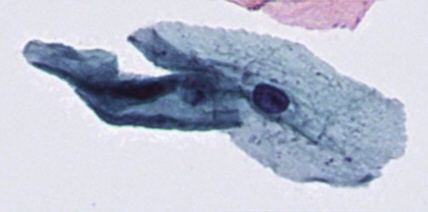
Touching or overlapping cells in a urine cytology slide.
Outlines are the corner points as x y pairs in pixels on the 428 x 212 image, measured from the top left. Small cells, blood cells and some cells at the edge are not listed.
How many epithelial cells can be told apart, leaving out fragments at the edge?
2 superficial squamous cells.
1. Superficial squamous epithelial cell: [22 46 24 59 38 74 78 90 92 112 106 124 158 129 247 127 244 126 247 119 244 94 216 71 118 75 119 63 115 55 109 51 76 49 46 39 33 39]
2. Superficial squamous epithelial cell: [130 34 133 45 155 66 172 72 193 103 210 110 216 128 226 130 239 148 278 175 297 182 324 182 336 188 364 188 377 179 386 163 400 158 406 150 406 112 400 100 386 97 366 84 346 78 298 42 246 30 224 30 181 22 159 22 138 28]